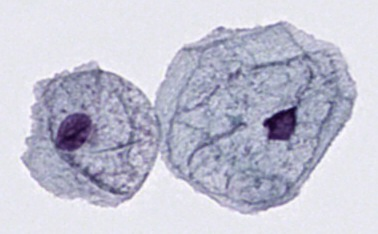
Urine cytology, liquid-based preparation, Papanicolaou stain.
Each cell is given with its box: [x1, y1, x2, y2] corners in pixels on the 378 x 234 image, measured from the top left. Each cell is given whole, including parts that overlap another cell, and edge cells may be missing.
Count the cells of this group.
In this view: 2 superficial squamous cells.
- [155, 21, 357, 215]: superficial squamous epithelial cell
- [23, 61, 161, 207]: superficial squamous epithelial cell